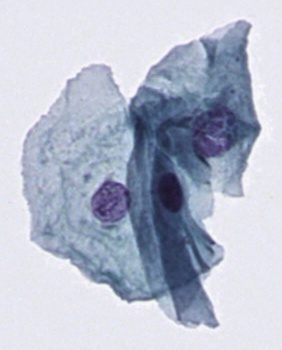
Urine cytology, liquid-based preparation, Papanicolaou stain.
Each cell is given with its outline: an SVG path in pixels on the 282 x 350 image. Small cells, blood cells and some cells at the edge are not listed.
1. Superficial squamous epithelial cell: d="M245 19L171 49L152 66L138 92L133 95L129 106L131 125L138 142H154L194 181L228 197H243V175L247 159L261 131V123L255 115L251 98V77L247 60V41L251 25Z"
2. Superficial squamous epithelial cell: d="M101 61L85 66L71 77L63 92L26 133L23 145V192L29 209V237L43 254L69 263L90 284L106 285L118 300L125 304H140L184 289L195 277L221 265L224 251L192 217L187 183L180 167L152 143L143 121L132 111L111 71Z"
3. Superficial squamous epithelial cell: d="M142 85L132 104L136 138L128 186L136 250L152 298L159 311L170 322L187 330L217 329L218 321L204 291L213 266L212 243L204 231L205 217L213 193L209 152L198 117L193 109L186 106V100L175 94L156 92L148 85Z"
3 superficial squamous cells.